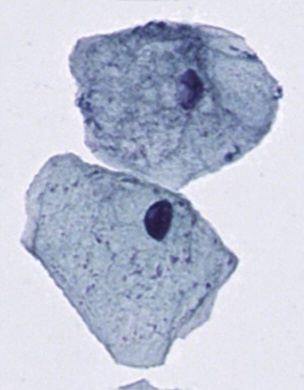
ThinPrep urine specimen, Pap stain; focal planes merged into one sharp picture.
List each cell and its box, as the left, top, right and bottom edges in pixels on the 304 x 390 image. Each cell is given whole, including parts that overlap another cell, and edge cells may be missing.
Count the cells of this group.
In this view: 2 superficial squamous cells.
Superficial squamous cells: left=68, top=21, right=282, bottom=191; left=20, top=153, right=238, bottom=369